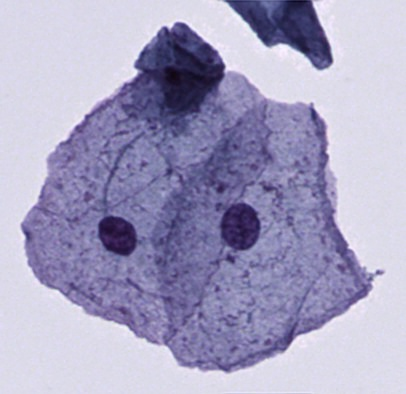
ThinPrep urine specimen, Pap stain; focal planes merged into one sharp picture.
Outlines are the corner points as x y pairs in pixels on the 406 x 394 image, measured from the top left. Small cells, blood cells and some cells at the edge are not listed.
Superficial squamous epithelial cell at [184 23 175 23 167 29 161 29 140 52 135 62 140 72 150 79 155 109 160 118 166 121 181 121 197 113 219 89 225 75 224 63 216 50]
Superficial squamous epithelial cell at [239 73 205 75 181 69 143 71 90 110 89 115 47 158 47 179 39 201 21 223 25 234 25 255 30 268 42 284 61 292 69 301 83 307 89 315 123 323 135 335 155 345 168 344 177 329 191 319 205 291 219 272 227 249 228 209 260 179 271 158 269 103]
Superficial squamous epithelial cell at [309 103 262 102 228 128 208 156 187 169 183 181 170 195 163 212 163 226 157 244 157 275 161 306 171 325 167 343 173 357 181 366 200 371 226 373 253 367 282 353 295 335 313 331 333 317 345 313 373 287 370 275 359 265 355 253 336 225 335 211 339 191 337 179 329 168 327 127 322 116]
In this view: 3 superficial squamous cells.